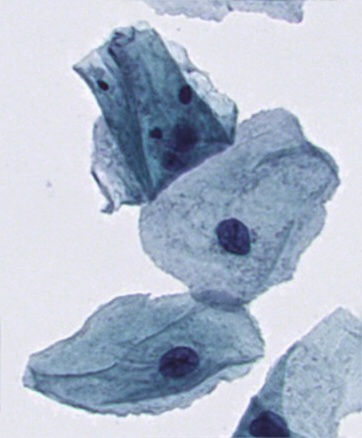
ThinPrep urine specimen, Pap stain; focal planes merged into one sharp picture.
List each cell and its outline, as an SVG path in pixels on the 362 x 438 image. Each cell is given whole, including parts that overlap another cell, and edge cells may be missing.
Superficial squamous cell at d="M148 23L116 28L99 49L79 60L73 67L75 73L90 86L103 113L93 132L91 175L105 199L104 209L109 213L119 205H141L151 201L178 177L226 150L235 140V129L239 120L237 105L224 95L202 98L199 92L211 89L208 78L197 71L191 74V79H186L181 66L187 61L185 54L179 49L171 50Z"
Superficial squamous cell at d="M287 109H268L238 124L228 142L195 167L177 175L141 208L139 238L144 251L154 264L187 285L198 302L209 307L230 309L246 305L269 288L292 278L299 257L325 225V202L339 187L337 163L330 154L306 139L298 119Z"
Superficial squamous cell at d="M265 343L259 324L250 310L225 293L197 291L192 295L164 297L124 295L111 300L93 313L83 329L71 338L33 355L23 381L27 386L44 392L60 403L89 413L156 415L173 409H185L213 392L219 383L241 379L263 357Z"
Superficial squamous cell at d="M354 313L346 309L334 310L273 363L263 388L252 399L239 421V437L323 438L334 437L339 433L341 419L361 409V323Z"
4 superficial squamous cells.